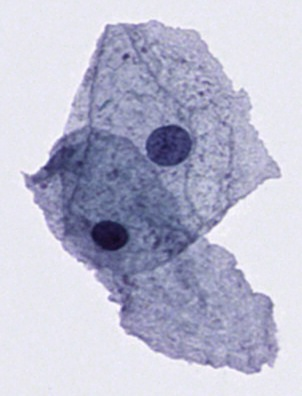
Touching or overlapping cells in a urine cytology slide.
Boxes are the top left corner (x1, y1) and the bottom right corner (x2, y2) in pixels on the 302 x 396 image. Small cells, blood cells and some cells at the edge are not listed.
1. Superficial squamous cell: x1=51, y1=20, x2=281, y2=272
2. Superficial squamous cell: x1=25, y1=125, x2=280, y2=375
2 superficial squamous cells.